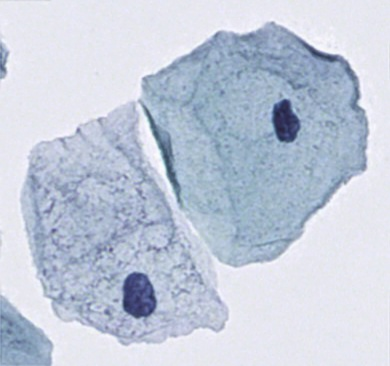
Papanicolaou-stained urine cytology from a healthy person.
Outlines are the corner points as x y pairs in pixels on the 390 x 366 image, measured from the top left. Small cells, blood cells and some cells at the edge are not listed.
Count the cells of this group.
In this view: 2 superficial squamous cells.
Superficial squamous epithelial cell at [276 23 265 23 256 31 243 35 232 31 220 31 196 50 141 81 141 103 151 133 161 151 177 202 211 253 220 262 231 267 265 263 284 254 286 248 302 235 308 218 319 211 341 185 367 167 365 147 369 136 369 121 359 106 361 86 358 77 341 56 315 50]
Superficial squamous epithelial cell at [31 149 29 169 21 189 21 210 35 271 46 296 53 303 56 316 63 321 83 323 109 333 125 345 159 345 168 339 188 335 201 327 219 331 225 326 229 311 218 295 217 268 213 254 204 241 193 233 187 220 171 205 165 184 150 165 139 135 139 109 136 103 125 103 109 115 85 123 71 136 42 142]